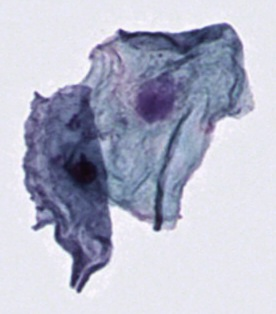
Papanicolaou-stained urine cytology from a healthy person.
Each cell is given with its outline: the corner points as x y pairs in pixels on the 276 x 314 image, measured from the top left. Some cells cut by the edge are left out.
- [226 23 214 23 183 33 116 31 90 53 90 71 83 81 83 89 92 117 92 133 74 149 77 175 84 185 100 185 114 205 125 209 159 233 173 230 179 221 184 187 207 153 217 125 224 117 238 119 253 111 254 99 244 69 244 49 235 30]: superficial squamous cell
- [66 85 49 97 40 94 34 96 32 109 24 125 26 154 22 165 25 187 36 205 36 217 32 227 37 231 52 230 57 242 72 258 70 287 75 291 82 291 91 275 103 268 112 256 112 219 108 205 108 169 96 136 90 91 86 85]: superficial squamous cell
In this view: 2 superficial squamous cells.